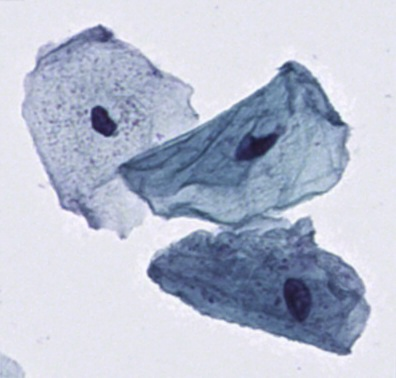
Urine cytology, liquid-based preparation, Papanicolaou stain.
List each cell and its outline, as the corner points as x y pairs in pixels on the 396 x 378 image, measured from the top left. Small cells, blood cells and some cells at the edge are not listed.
1. Superficial squamous epithelial cell: [98 25 66 43 46 43 38 49 36 65 24 80 26 95 22 115 62 207 80 213 92 228 110 229 126 239 145 217 145 201 157 193 170 191 177 186 200 152 203 142 198 134 200 119 192 109 193 88 178 77 160 70 137 48 117 38 110 29]
2. Superficial squamous epithelial cell: [350 128 335 112 324 89 307 68 294 61 287 61 269 84 210 123 204 123 186 135 152 147 129 161 122 169 122 181 147 203 153 214 160 217 188 217 216 223 222 227 243 229 330 191 340 181 350 161 346 147]
3. Superficial squamous epithelial cell: [150 261 148 275 164 293 173 295 202 315 314 345 330 353 350 355 354 343 360 338 370 319 370 303 364 296 366 287 346 261 317 245 314 239 314 223 306 217 290 224 278 215 258 215 243 225 229 227 218 235 207 231 195 231 164 248]
In this view: 3 superficial squamous cells.